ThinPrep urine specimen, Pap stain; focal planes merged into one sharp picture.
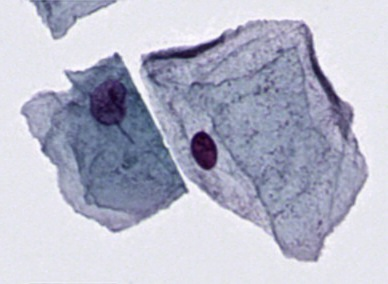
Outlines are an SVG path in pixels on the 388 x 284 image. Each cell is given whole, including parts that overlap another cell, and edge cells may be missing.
Superficial squamous epithelial cell at d="M111 54L92 68L66 73L70 82L67 90H44L23 105L22 114L42 147L44 156L56 164L60 191L70 206L111 231L121 232L158 210L166 209L183 196L188 188L132 80L131 72L120 55Z"
Superficial squamous epithelial cell at d="M145 55L142 58V79L146 84L158 128L190 182L220 206L264 228L276 240L286 257L301 262H316L322 253L326 236L344 220L356 202V196L368 178V166L352 130L354 110L336 94L324 76L314 52L309 27L299 20H253L231 28L204 44L174 46Z"
Cells identified: 2 superficial squamous cells.